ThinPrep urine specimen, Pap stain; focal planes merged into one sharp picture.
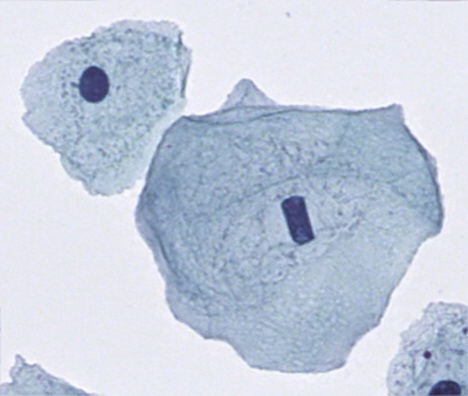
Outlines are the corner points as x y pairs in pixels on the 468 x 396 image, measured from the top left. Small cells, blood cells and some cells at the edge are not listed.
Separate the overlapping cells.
Cells identified: 2 superficial squamous cells.
1. Superficial squamous epithelial cell: [173 22 122 20 110 26 96 28 89 36 74 38 58 45 26 74 20 90 26 106 23 122 41 141 58 152 68 174 95 196 113 196 136 185 154 158 171 124 186 109 184 89 192 64 192 52 185 44 181 30]
2. Superficial squamous epithelial cell: [243 80 237 84 224 106 214 114 186 114 165 131 146 172 134 216 140 236 152 248 156 266 166 284 166 302 180 322 191 326 204 338 224 340 246 363 258 370 304 374 330 372 344 366 356 342 378 326 390 302 390 296 407 272 420 245 442 229 444 204 438 186 436 162 406 127 402 106 394 104 370 110 278 106 266 98 255 83]